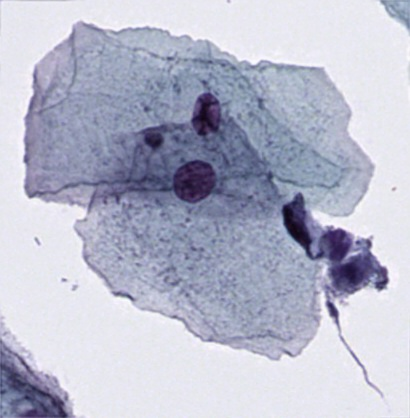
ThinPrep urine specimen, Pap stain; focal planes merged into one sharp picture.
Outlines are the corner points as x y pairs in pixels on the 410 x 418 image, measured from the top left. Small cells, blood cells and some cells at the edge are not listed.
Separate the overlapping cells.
2 superficial squamous cells.
Superficial squamous epithelial cell at [34 65 34 90 23 117 23 190 29 197 78 207 151 200 187 212 244 221 268 217 295 207 313 207 333 216 347 215 370 186 373 162 348 131 352 115 351 105 341 98 335 84 321 67 302 63 271 63 265 58 251 67 247 62 238 61 229 52 206 42 196 42 191 36 173 37 166 31 145 24 116 32 84 22 76 22 71 36 52 48]
Superficial squamous epithelial cell at [118 135 113 155 94 163 92 190 86 211 81 221 74 222 82 245 82 257 112 292 127 297 133 307 174 317 197 338 208 344 223 342 229 347 242 347 245 351 259 353 264 358 279 360 282 354 290 358 300 356 320 327 323 269 329 250 328 236 323 226 306 215 298 215 282 197 267 168 255 155 251 141 238 128 234 119 203 118 190 124 160 126 152 130]